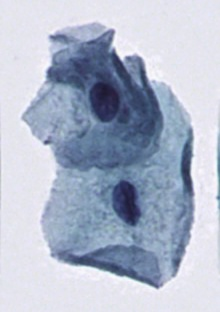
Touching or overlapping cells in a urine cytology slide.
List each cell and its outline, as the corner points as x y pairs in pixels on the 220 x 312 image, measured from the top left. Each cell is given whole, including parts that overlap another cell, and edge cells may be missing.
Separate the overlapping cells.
In this view: 2 superficial squamous cells.
Superficial squamous epithelial cell at [53 33 50 38 51 67 42 88 22 116 34 136 53 148 61 165 78 170 128 166 147 157 160 134 162 114 142 59 130 56 120 60 114 51 113 32 101 24 72 26]
Superficial squamous epithelial cell at [146 80 132 85 127 99 116 114 54 148 58 171 43 208 40 224 51 255 61 263 70 266 92 266 116 276 162 288 178 274 192 233 192 124 190 116 171 89 160 82]